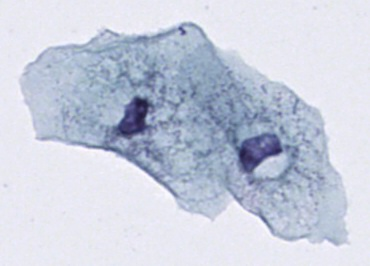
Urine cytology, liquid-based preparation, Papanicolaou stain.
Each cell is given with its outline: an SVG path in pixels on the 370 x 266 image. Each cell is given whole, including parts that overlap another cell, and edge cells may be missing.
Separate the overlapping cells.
In this view: 2 superficial squamous cells.
Superficial squamous cell at d="M25 68L20 79L21 93L31 112L37 138L117 153L151 175L176 198L181 209L211 219L225 211L246 167L255 155L257 141L268 122L267 101L271 95V87L276 85L264 78L259 71L246 66L237 53L216 48L199 25L191 21H183L149 35H121L103 29L85 45L50 47Z"
Superficial squamous cell at d="M205 46L180 72V90L175 99L176 111L172 124L203 144L214 173L228 185L247 210L264 218L268 230L275 237L283 241L306 238L313 244L328 238L334 245L350 244L348 197L342 177L331 161L326 123L321 110L302 100L288 82L278 81L266 85L248 82L229 68L211 46Z"